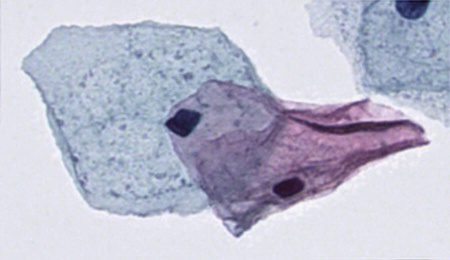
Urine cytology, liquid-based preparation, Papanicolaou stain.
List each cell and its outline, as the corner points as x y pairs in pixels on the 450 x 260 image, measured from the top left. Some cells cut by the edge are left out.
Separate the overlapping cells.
Cells identified: 2 superficial squamous cells.
- [21 63 23 72 31 78 47 108 49 126 60 148 63 162 81 196 95 210 122 216 194 216 203 210 241 199 252 188 274 154 289 111 288 105 259 80 243 50 231 42 223 30 213 26 159 24 153 20 105 26 59 26]: superficial squamous epithelial cell
- [173 121 175 151 191 174 193 182 205 194 215 216 237 238 265 218 299 202 331 194 373 162 399 152 417 150 429 143 429 136 418 124 395 109 371 100 345 104 287 104 271 92 258 92 224 84 210 84 201 88]: superficial squamous epithelial cell